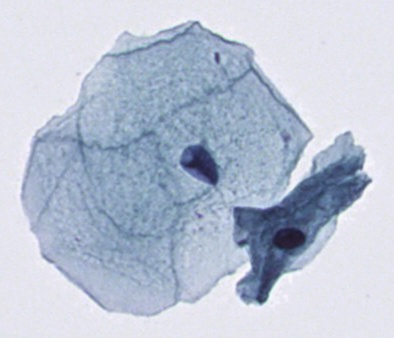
ThinPrep urine specimen, Pap stain; focal planes merged into one sharp picture.
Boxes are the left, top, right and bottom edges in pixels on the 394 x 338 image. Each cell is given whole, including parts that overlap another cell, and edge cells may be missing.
Superficial squamous cells: left=21, top=21, right=311, bottom=317; left=233, top=133, right=371, bottom=305
In this view: 2 superficial squamous cells.